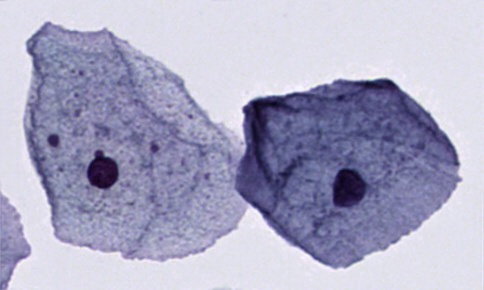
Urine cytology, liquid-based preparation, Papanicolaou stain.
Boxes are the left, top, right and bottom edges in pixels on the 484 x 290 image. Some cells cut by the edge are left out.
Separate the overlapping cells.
Cells identified: 2 superficial squamous cells.
- left=23, top=23, right=271, bottom=262: superficial squamous epithelial cell
- left=236, top=79, right=460, bottom=269: superficial squamous epithelial cell